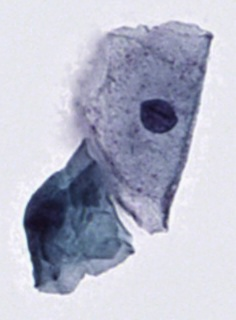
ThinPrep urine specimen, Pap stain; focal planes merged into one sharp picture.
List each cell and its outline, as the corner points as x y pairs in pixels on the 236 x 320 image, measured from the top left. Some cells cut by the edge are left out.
- [186 22 166 22 152 28 122 26 109 31 94 42 89 56 72 80 70 110 74 126 88 141 104 190 111 195 116 208 148 233 158 236 166 233 170 226 168 216 186 166 212 35 208 30]: superficial squamous cell
- [91 134 84 138 65 167 34 192 24 212 24 230 32 259 34 284 40 292 70 294 77 289 84 277 112 270 134 253 132 233 116 206 116 173]: superficial squamous cell
Cells identified: 2 superficial squamous cells.